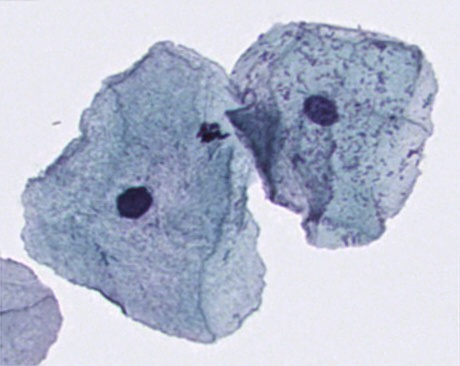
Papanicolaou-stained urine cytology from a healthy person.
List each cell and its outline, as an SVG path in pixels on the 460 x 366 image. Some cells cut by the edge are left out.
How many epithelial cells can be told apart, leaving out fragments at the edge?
2 superficial squamous cells.
- d="M275 25L248 48L233 67L230 87L237 106L228 114L230 125L252 153L262 178L264 193L272 203L282 205L301 217L303 235L309 244L322 249H345L374 243L384 234L386 220L397 215L407 202L420 175L424 145L434 129L432 108L438 95L435 71L418 46L386 34L326 23L296 21Z": superficial squamous epithelial cell
- d="M160 41L154 44L137 64L104 79L95 99L80 116L79 135L68 143L47 170L27 182L22 193L24 227L21 239L31 258L51 268L70 283L84 285L100 292L118 305L126 317L170 336L210 345L234 333L245 318L257 311L262 301L266 265L258 254L260 229L248 208V187L277 154L282 136V121L274 109L259 107L244 99L233 87L224 67L190 47L176 45L171 41Z": superficial squamous epithelial cell